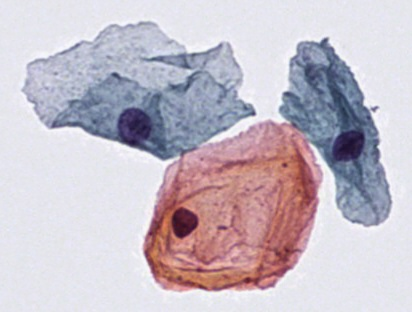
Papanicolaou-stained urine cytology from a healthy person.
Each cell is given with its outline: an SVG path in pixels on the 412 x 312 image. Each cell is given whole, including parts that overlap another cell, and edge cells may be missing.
1. Superficial squamous epithelial cell: d="M254 108L238 95L242 84V72L228 42H223L212 50L188 52L150 20L126 26L112 24L91 42H79L52 57L30 62L26 68L24 96L31 101L38 118L48 128L74 126L98 138L150 152L162 160H174L176 156L210 140L242 118L252 116Z"
2. Superficial squamous epithelial cell: d="M305 40L296 47L288 62V88L280 98L281 115L306 134L332 168L336 180L334 200L344 218L363 226H378L392 210V198L380 158L378 128L364 102L356 78L345 61L335 53L330 41Z"
3. Superficial squamous epithelial cell: d="M292 122L260 120L234 136L197 146L178 156L167 166L156 194L154 212L142 246L151 274L160 288L170 292L269 290L298 264L310 241L318 210V188L324 174L304 134Z"
3 superficial squamous cells.